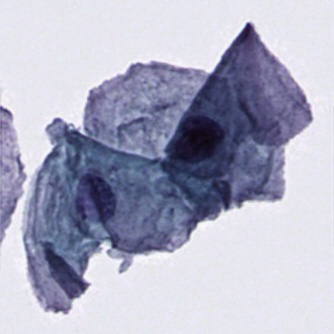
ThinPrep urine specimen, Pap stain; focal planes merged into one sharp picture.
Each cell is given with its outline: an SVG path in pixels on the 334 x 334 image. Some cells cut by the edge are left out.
- d="M251 20L247 21L243 32L202 83L190 110L166 145L163 154L164 168L193 211L209 222H217L238 205L284 199L287 144L305 132L313 122L314 113L308 95L283 65L277 53L259 35Z": superficial squamous cell
- d="M211 71L185 68L172 63H141L115 71L94 83L89 89L84 103L82 134L119 153L152 161L155 166L153 181L163 198V239L158 242L112 241L124 254L146 256L185 248L187 238L203 220L193 211L164 168L163 154Z": superficial squamous cell
- d="M56 121L52 125L51 133L55 146L32 181L25 208L23 240L27 251V277L41 307L50 313L65 315L69 313L74 300L84 293L87 287V265L105 242H158L165 233L161 221L163 198L153 181L154 163L107 148L73 130L66 123Z": superficial squamous cell
Cells identified: 3 superficial squamous cells.